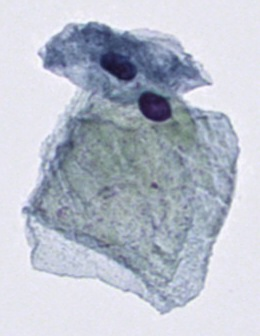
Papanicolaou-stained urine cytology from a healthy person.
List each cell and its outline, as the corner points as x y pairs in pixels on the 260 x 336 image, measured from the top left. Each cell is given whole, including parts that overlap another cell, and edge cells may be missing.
- [40 50 40 58 46 70 72 80 82 90 99 94 113 104 140 104 144 97 153 92 180 96 212 84 206 68 186 54 174 36 141 28 117 32 100 22 69 24 48 40]: superficial squamous epithelial cell
- [82 90 73 97 59 118 54 132 42 144 40 178 22 210 26 240 30 248 30 262 36 269 58 276 97 278 142 297 159 313 168 314 170 310 189 303 201 293 206 282 212 246 226 222 234 200 238 178 236 134 226 114 190 107 166 88 152 86 131 98 117 98 94 90]: superficial squamous epithelial cell
In this view: 2 superficial squamous cells.